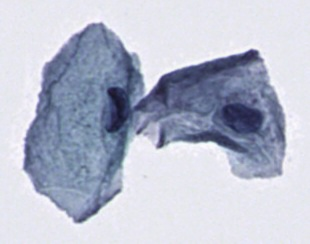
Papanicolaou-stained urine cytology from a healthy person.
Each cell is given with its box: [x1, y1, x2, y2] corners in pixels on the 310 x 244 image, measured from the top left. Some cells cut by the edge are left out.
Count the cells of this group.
Cells identified: 2 superficial squamous cells.
Superficial squamous cells: [23, 22, 145, 222]; [133, 50, 285, 180]